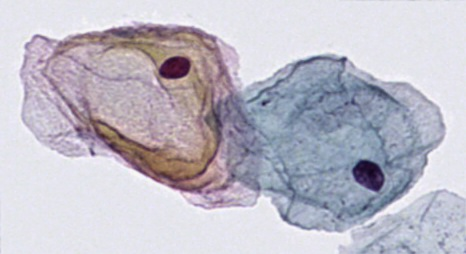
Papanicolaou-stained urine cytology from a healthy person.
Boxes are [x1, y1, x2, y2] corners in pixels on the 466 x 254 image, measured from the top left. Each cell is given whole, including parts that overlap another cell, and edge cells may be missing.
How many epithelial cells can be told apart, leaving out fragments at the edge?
Cells identified: 2 superficial squamous cells.
- [20, 23, 263, 207]: superficial squamous epithelial cell
- [213, 55, 445, 233]: superficial squamous epithelial cell